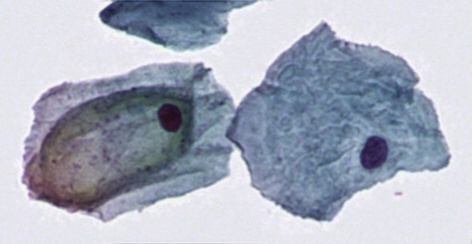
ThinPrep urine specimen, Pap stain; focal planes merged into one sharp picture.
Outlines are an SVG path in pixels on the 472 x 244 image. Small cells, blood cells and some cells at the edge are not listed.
- d="M321 22L276 58L267 70L263 83L244 96L230 126V138L246 162L252 186L264 198L292 216L328 222L356 193L378 182H385L402 170L433 172L446 167L450 161V150L440 130L435 106L425 93L416 88V75L402 58L378 46H362L338 39L330 25Z": superficial squamous epithelial cell
- d="M236 102L230 92L215 79L209 65L202 62H170L143 66L121 76L122 83L119 86L108 85V80L65 82L48 90L40 102L48 103L72 90L86 94L50 116H43L34 109L36 122L31 137L26 142L22 168L24 186L31 198L38 202H48L68 212L87 214L100 220H112L121 214L143 210L162 200L206 188L226 178L230 173V161L238 137Z": superficial squamous epithelial cell
2 superficial squamous cells.